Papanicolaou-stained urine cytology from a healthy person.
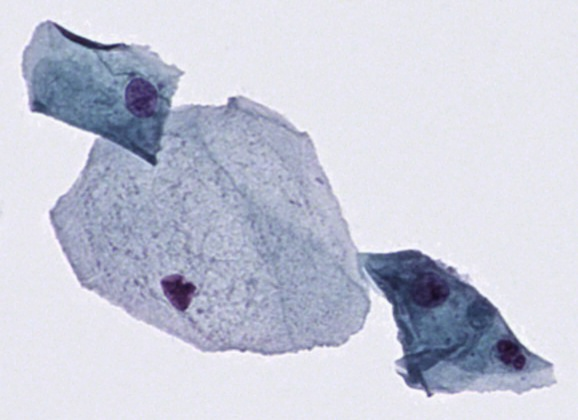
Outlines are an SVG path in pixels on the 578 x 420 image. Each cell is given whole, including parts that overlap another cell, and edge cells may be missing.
1. Superficial squamous cell: d="M39 24L21 60V72L27 84V101L30 108L75 128L99 134L141 159L153 162L159 154L165 125L173 106V95L181 80L180 70L171 64H165L150 48L141 44H104L67 32L56 22Z"
2. Superficial squamous cell: d="M49 213L58 242L85 288L125 308L131 316L157 326L205 352L237 350L276 356L319 346L334 348L345 344L351 335L360 331L369 314L371 298L361 259L351 241L339 202L317 159L314 143L285 116L245 96H233L221 106H177L159 121L138 125L122 139L98 138L92 144L83 172L71 190L58 199Z"
3. Superficial squamous cell: d="M364 254L360 258L363 270L393 308L397 336L405 352L395 366L398 373L410 380L440 366H452L464 372L476 369L486 344L505 327L495 306L451 266L436 262L417 250H401L391 254Z"
4. Superficial squamous cell: d="M395 366L408 385L428 394H455L465 390L524 394L549 388L557 382L552 363L526 349L513 336L501 312L490 301L467 286L455 290L435 308L431 317L429 344L407 353Z"
Cells identified: 4 superficial squamous cells.